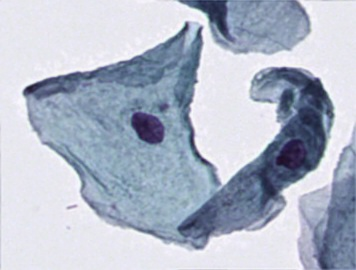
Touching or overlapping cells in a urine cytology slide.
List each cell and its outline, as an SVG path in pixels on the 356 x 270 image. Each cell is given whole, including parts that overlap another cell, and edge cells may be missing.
1. Superficial squamous cell: d="M253 74L247 86L250 97L274 109L278 127L285 138L301 146L324 148L328 145L335 123V109L314 74L293 64L270 65Z"
2. Superficial squamous cell: d="M24 89L28 120L38 138L75 169L82 180L80 195L106 223L154 235L166 243H176L193 251L206 247L208 239L214 235L221 188L216 167L196 148L194 127L190 119V107L202 55V29L199 23L186 24L175 36L138 57L92 71L44 79Z"
3. Superficial squamous cell: d="M314 103L304 105L269 141L256 162L255 171L262 190L263 207L266 210L281 191L308 177L323 160L326 121Z"
4. Superficial squamous cell: d="M274 158L268 151L261 153L201 209L184 220L177 231L189 240L222 241L243 236L251 230L275 222L286 207V196Z"
In this view: 4 superficial squamous cells.